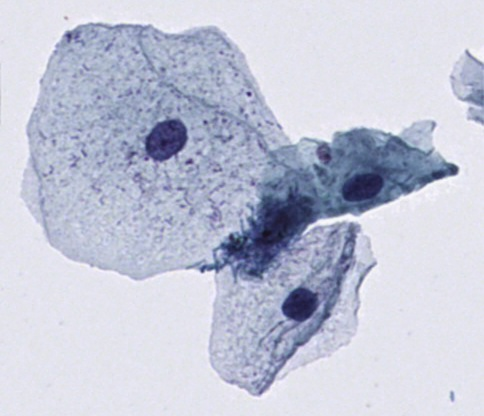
Touching or overlapping cells in a urine cytology slide.
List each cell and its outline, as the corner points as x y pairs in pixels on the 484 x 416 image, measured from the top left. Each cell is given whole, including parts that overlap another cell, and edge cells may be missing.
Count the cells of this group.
Cells identified: 3 superficial squamous cells.
Superficial squamous epithelial cell at [63 35 48 61 40 83 40 96 28 121 26 131 30 143 30 158 20 191 22 200 34 218 42 224 44 234 55 249 71 260 102 270 120 272 136 280 145 280 170 270 189 268 210 272 228 266 242 267 248 276 253 276 291 245 315 221 316 208 303 188 304 171 298 152 269 110 245 57 224 32 215 26 198 26 178 34 166 34 151 26 94 22 81 24]
Superficial squamous epithelial cell at [460 170 435 150 432 145 432 133 436 127 430 120 415 122 400 136 372 128 352 128 336 132 328 142 304 138 282 156 265 177 262 184 260 224 268 227 282 217 310 222 318 218 345 214 360 215 416 192 430 182 452 178]
Superficial squamous epithelial cell at [295 197 284 202 264 200 260 206 260 226 256 236 251 242 235 242 228 245 222 252 222 263 214 275 216 297 212 308 212 331 208 345 210 364 224 381 241 387 253 396 264 394 278 377 286 372 320 360 351 340 358 328 360 284 376 266 372 244 355 222 323 224 306 229 314 219 314 209 310 200]